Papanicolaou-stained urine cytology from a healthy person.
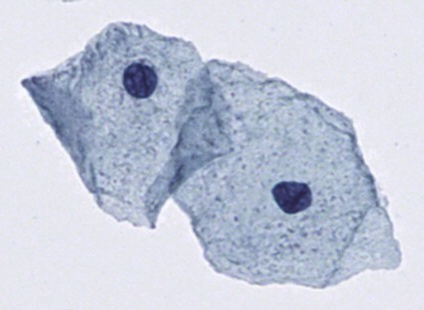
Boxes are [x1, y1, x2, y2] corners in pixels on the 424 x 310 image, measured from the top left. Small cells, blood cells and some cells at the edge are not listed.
Superficial squamous cells: [22, 23, 230, 229]; [160, 59, 402, 287]
In this view: 2 superficial squamous cells.